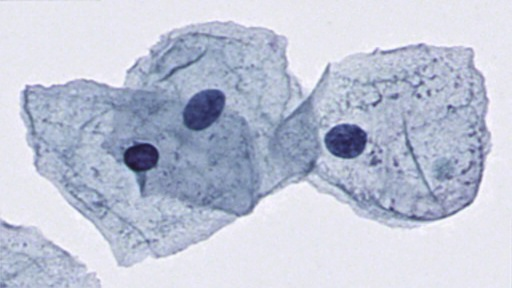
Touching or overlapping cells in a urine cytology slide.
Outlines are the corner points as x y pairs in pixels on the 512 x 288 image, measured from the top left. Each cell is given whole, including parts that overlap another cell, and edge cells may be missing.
Superficial squamous cell at [174 29 161 37 152 50 127 72 126 86 114 115 110 145 146 194 165 196 188 206 218 208 234 215 246 216 252 212 261 196 302 180 320 154 314 108 306 98 301 82 288 65 288 41 282 35 266 28 248 28 233 22 200 22]
Superficial squamous cell at [473 49 464 46 442 48 428 44 412 44 394 50 352 54 331 64 324 70 310 98 273 132 268 146 268 162 284 185 306 180 314 190 344 202 358 216 392 228 415 228 460 212 476 197 492 146 490 130 486 126 490 102 483 75 474 66]
Superficial squamous cell at [23 90 20 96 20 115 26 125 27 142 34 152 35 168 57 186 69 205 84 214 105 235 113 248 116 262 122 266 134 266 149 256 164 258 175 254 188 245 206 240 236 218 250 214 256 206 256 147 252 128 244 116 222 107 210 96 177 100 160 92 115 88 88 78 78 78 52 86 33 85]
In this view: 3 superficial squamous cells.